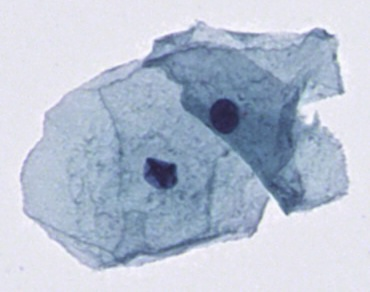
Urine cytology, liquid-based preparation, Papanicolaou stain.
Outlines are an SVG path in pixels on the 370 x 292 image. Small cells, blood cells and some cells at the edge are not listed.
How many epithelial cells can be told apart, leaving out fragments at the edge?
In this view: 2 superficial squamous cells.
Superficial squamous cell at d="M159 36L146 57L144 67L167 76L171 83L183 88L184 113L196 126L216 139L241 166L257 177L267 192L277 199L285 213L295 214L324 206L331 207L342 200L344 202L353 194L356 179L339 139L326 126L305 117L301 112V108L307 103L335 98L344 92L336 31L325 26L293 31L239 29L201 20L175 33L164 32Z"
Superficial squamous cell at d="M294 91L281 79L243 54L192 44L173 54L149 56L141 62H129L110 68L89 83L73 89L62 101L47 110L43 120V137L29 152L21 168L23 212L78 261L95 270H108L117 266H142L183 254L199 246L247 238L259 227L269 196L290 164L303 126L297 111L299 102Z"